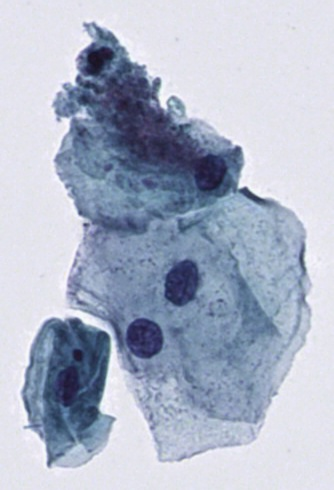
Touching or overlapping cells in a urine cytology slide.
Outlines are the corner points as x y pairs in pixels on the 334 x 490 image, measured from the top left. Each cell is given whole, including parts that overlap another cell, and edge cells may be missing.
Superficial squamous epithelial cell at [244 153 239 146 223 138 212 124 182 115 171 115 157 122 73 118 64 141 55 154 55 169 68 195 76 202 82 219 109 229 118 236 135 237 144 234 147 226 166 216 191 215 233 195 245 166]
Superficial squamous epithelial cell at [249 189 240 187 220 200 207 203 202 209 182 217 141 211 107 217 87 227 77 247 67 276 65 305 74 311 88 313 103 322 116 336 117 365 127 375 127 386 153 434 155 453 164 463 180 461 207 449 233 447 251 441 259 431 267 407 288 373 294 356 305 345 311 323 311 309 307 301 311 279 303 260 305 229 289 209]
Superficial squamous epithelial cell at [76 318 63 321 49 319 42 324 31 346 29 365 21 391 29 425 43 438 47 447 47 463 55 469 84 464 105 447 115 425 114 418 101 409 113 347 111 337]
3 superficial squamous cells.